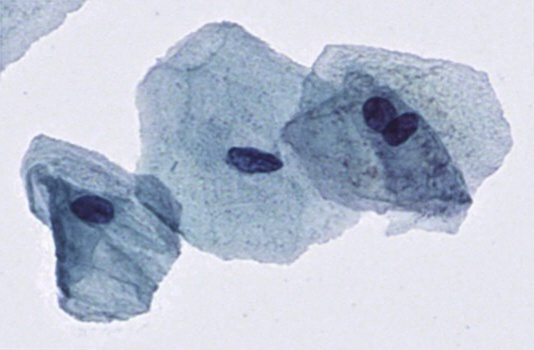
Urine cytology, liquid-based preparation, Papanicolaou stain.
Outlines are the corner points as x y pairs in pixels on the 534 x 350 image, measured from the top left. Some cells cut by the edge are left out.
1. Superficial squamous cell: [324 48 301 87 301 98 294 116 283 128 286 143 295 156 299 169 323 199 359 213 368 211 384 215 395 212 408 218 413 227 424 231 457 231 471 205 472 192 497 171 511 149 509 125 503 117 488 77 477 69 441 59 425 59 410 53 396 53 360 45 329 45]
2. Superficial squamous cell: [211 23 172 46 145 75 135 90 141 135 141 156 135 174 135 194 140 203 167 227 207 253 213 253 221 259 252 259 262 263 288 265 310 245 327 242 347 230 363 211 372 208 383 185 375 147 353 105 327 81 287 55 278 53 246 32 242 26 231 21]
3. Superficial squamous cell: [37 135 21 163 21 179 31 212 39 221 47 223 53 231 57 257 55 276 59 291 57 301 60 307 77 321 85 323 124 321 146 313 151 307 155 289 169 273 181 251 181 203 171 189 155 177 133 175 99 152 49 136]
In this view: 3 superficial squamous cells.